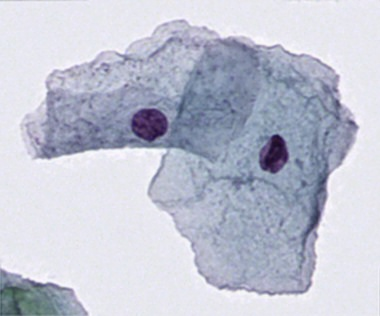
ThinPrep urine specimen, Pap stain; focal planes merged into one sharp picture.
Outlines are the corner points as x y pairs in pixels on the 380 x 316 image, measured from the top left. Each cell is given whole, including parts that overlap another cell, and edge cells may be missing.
Superficial squamous epithelial cell at [258 50 253 41 242 36 218 38 217 33 209 28 194 26 186 20 175 20 160 24 148 37 132 42 123 54 102 52 92 62 51 72 46 80 48 91 44 102 38 110 30 112 23 119 20 126 28 154 34 158 55 158 91 150 172 148 205 160 215 160 239 137 258 102 262 88 262 66]
Superficial squamous epithelial cell at [227 37 218 40 207 50 192 74 170 128 170 150 162 156 158 172 148 187 148 194 158 208 169 213 179 233 191 244 196 270 210 286 233 292 248 290 266 296 302 294 310 288 316 268 318 224 322 220 328 200 328 178 330 172 343 163 354 145 358 125 347 107 340 102 340 80 330 66 308 54 291 54 277 44 258 46 243 36]
2 superficial squamous cells.